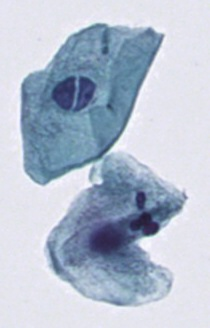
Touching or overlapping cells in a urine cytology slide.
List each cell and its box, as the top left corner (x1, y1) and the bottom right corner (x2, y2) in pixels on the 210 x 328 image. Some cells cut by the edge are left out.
Superficial squamous cells: x1=21, y1=24, x2=163, y2=184; x1=45, y1=152, x2=187, y2=306
2 superficial squamous cells.